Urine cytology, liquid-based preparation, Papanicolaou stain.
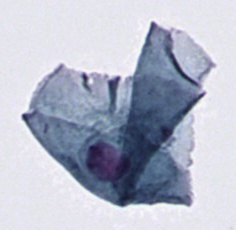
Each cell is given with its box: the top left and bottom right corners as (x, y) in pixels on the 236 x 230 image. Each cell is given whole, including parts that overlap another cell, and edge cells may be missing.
- (119, 20), (216, 197): superficial squamous cell
- (22, 65), (204, 207): superficial squamous cell
2 superficial squamous cells.